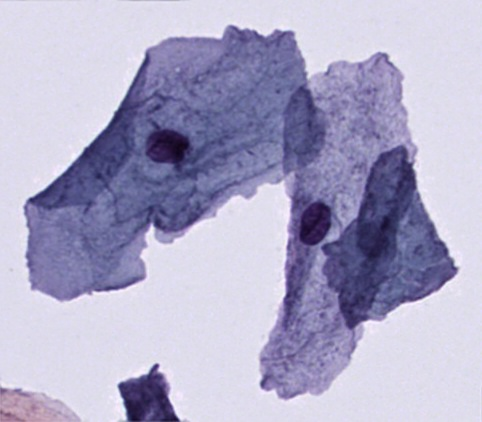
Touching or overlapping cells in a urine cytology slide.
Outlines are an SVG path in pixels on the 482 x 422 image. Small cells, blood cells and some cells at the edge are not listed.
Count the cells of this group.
In this view: 3 superficial squamous cells.
- d="M294 35L289 31L260 35L253 29L230 25L220 39L171 37L151 47L120 109L105 131L59 179L39 195L31 197L23 208L29 227L27 267L31 287L55 299L70 301L88 292L110 291L137 283L143 277L141 251L145 246L147 231L151 227L155 229L159 242L171 243L193 224L213 216L230 198L237 195L252 197L262 184L278 183L289 174L312 164L325 146L329 119L309 89L306 65Z": superficial squamous epithelial cell
- d="M385 53L366 60L343 61L331 65L325 74L305 81L286 110L283 185L292 201L288 269L282 307L271 328L269 342L263 350L260 363L263 390H274L277 396L286 400L302 393L311 397L353 360V352L369 332L365 325L366 319L376 305L385 279L401 249L399 230L411 206L412 175L416 167L417 151L411 137L410 119L401 103L403 74Z": superficial squamous epithelial cell
- d="M412 145L388 150L377 157L367 176L357 213L340 235L325 246L323 280L336 293L343 319L355 326L367 321H379L405 303H417L421 299H427L452 280L459 271L449 249L439 238L417 191V175L413 167L417 149Z": superficial squamous epithelial cell